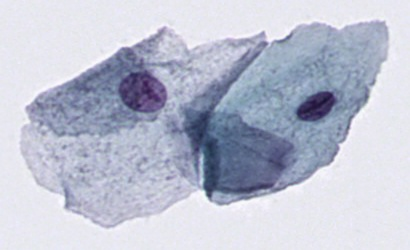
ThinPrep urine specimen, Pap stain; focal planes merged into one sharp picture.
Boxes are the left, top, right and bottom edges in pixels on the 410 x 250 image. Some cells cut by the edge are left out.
Superficial squamous cells: left=185, top=21, right=389, bottom=205; left=21, top=27, right=267, bottom=227
2 superficial squamous cells.